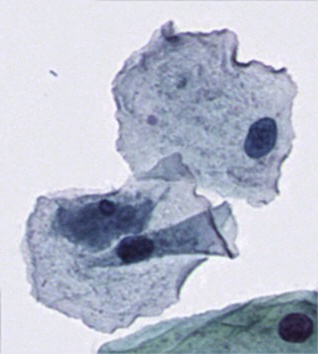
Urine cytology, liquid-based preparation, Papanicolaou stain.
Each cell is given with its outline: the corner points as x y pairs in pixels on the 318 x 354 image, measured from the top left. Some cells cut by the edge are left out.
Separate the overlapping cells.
In this view: 2 superficial squamous cells.
- [164 25 143 49 128 57 114 79 112 90 119 125 115 145 119 155 141 177 189 181 205 193 241 199 255 207 269 204 279 193 281 166 293 147 295 132 291 123 291 111 297 94 297 83 283 69 275 69 260 61 240 63 235 55 237 35 229 29 206 33 180 33 172 24]: superficial squamous epithelial cell
- [230 202 216 203 210 193 203 192 195 183 189 181 166 181 137 174 117 183 85 189 49 191 36 201 20 239 20 258 26 275 26 288 35 304 42 310 55 316 71 318 104 337 117 336 127 331 146 313 158 317 180 307 179 294 201 263 209 259 227 260 233 254 240 254 239 230]: superficial squamous epithelial cell